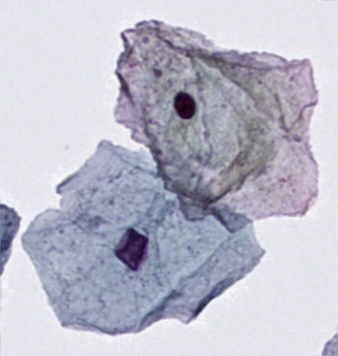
Urine cytology, liquid-based preparation, Papanicolaou stain.
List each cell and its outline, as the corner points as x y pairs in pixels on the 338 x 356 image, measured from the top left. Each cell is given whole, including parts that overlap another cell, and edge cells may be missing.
1. Superficial squamous cell: [124 32 125 50 115 64 119 96 113 116 118 124 131 132 135 142 149 148 161 178 169 190 181 199 187 211 193 214 208 212 231 222 251 222 269 216 301 216 312 207 319 196 319 168 309 146 309 123 319 101 319 94 313 76 313 65 309 60 287 60 267 52 221 50 203 34 157 20 139 22 135 28]
2. Superficial squamous cell: [105 141 81 168 58 185 61 207 41 212 24 231 21 242 26 254 39 274 51 308 64 328 120 336 141 332 165 318 173 318 187 324 211 300 225 292 231 284 245 278 256 267 263 256 263 250 255 238 253 225 247 216 220 204 214 190 200 184 191 166 179 157 124 148]
2 superficial squamous cells.